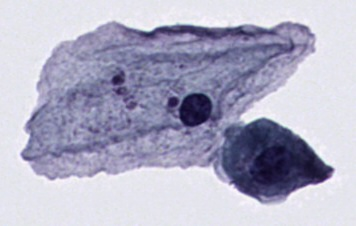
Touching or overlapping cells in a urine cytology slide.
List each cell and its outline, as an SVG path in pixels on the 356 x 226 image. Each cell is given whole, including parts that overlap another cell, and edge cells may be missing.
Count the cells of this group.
In this view: 2 superficial squamous cells.
- d="M316 37L305 25L289 21L272 29L256 25H164L153 31H134L118 23H107L78 39L64 41L54 49L38 79V105L26 125L28 145L24 148L22 159L47 179L88 177L94 173H124L138 167H208L215 164L228 147L238 143L244 134L242 119L253 104L288 81L301 60L316 49Z": superficial squamous cell
- d="M214 163L218 179L232 184L265 205H280L296 190L314 183H324L334 173L306 141L274 120L258 117L250 123H234L226 135V145Z": superficial squamous cell